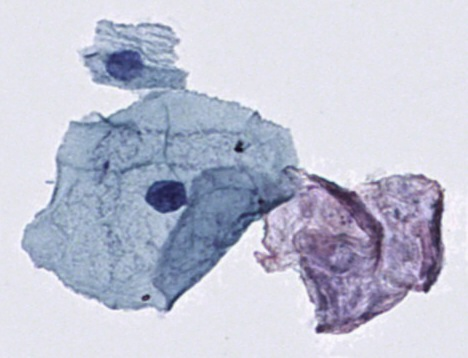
Touching or overlapping cells in a urine cytology slide.
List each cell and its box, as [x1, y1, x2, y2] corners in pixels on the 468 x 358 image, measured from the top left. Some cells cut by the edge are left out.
Superficial squamous cells: [80, 19, 188, 91]; [22, 88, 304, 313]; [350, 171, 445, 295]; [259, 164, 385, 279]; [294, 229, 409, 337]
Cells identified: 5 superficial squamous cells.